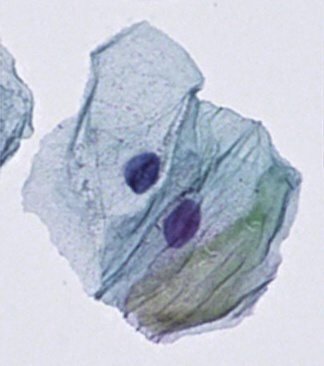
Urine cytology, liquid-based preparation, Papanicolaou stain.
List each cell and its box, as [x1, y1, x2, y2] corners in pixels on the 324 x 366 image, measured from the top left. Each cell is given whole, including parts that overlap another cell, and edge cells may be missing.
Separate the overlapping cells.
Cells identified: 2 superficial squamous cells.
- [22, 21, 216, 309]: superficial squamous cell
- [96, 95, 302, 345]: superficial squamous cell